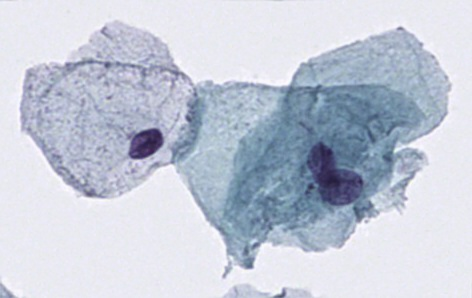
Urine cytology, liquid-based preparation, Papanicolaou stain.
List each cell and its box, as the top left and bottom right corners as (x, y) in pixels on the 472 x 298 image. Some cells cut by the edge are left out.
Superficial squamous cells: (20, 21), (204, 199); (223, 23), (456, 243); (170, 80), (431, 273)
3 superficial squamous cells.